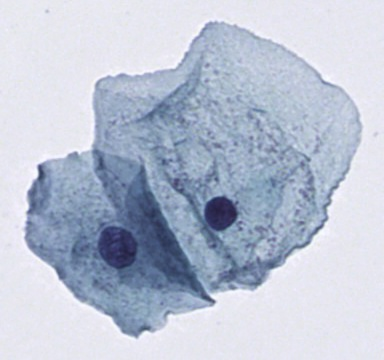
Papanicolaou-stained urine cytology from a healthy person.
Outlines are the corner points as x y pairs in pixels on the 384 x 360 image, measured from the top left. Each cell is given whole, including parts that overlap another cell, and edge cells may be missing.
- [212 22 194 38 179 67 138 76 107 76 97 81 92 102 94 147 90 157 94 174 104 194 114 202 157 269 174 281 194 284 206 292 221 294 237 288 253 290 262 285 273 269 308 244 326 224 328 204 334 190 350 168 360 142 362 124 350 96 340 86 323 81 315 69 294 52 270 40 256 37 240 26]: superficial squamous epithelial cell
- [39 166 38 176 28 190 26 244 58 272 60 280 80 301 108 314 119 329 130 336 142 336 162 330 170 314 182 314 213 304 212 294 200 280 161 212 140 163 120 154 92 150 75 152 59 160 47 160]: superficial squamous epithelial cell
2 superficial squamous cells.